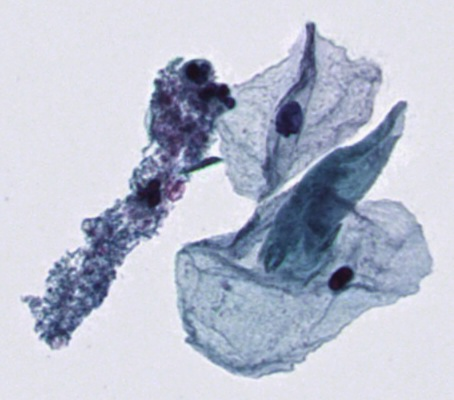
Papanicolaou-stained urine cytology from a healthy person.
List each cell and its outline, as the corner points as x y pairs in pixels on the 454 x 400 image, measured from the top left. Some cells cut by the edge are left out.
- [373 60 351 60 340 45 323 38 313 24 308 24 283 62 233 88 218 84 215 126 226 171 236 192 246 198 261 200 282 187 314 160 356 135 373 116 373 100 383 78 380 68]: superficial squamous epithelial cell
- [405 102 397 104 385 122 368 137 351 148 336 150 314 165 281 198 273 227 248 265 255 280 298 296 319 294 330 289 333 274 340 261 338 234 343 223 371 190 379 172 386 165 393 146 403 131 407 113]: superficial squamous epithelial cell
- [411 212 395 200 354 202 339 192 303 179 274 203 273 219 265 229 250 223 237 234 221 234 185 244 175 258 177 308 185 340 193 350 238 376 264 378 269 374 291 371 309 354 341 334 363 312 388 306 418 293 424 278 433 268 433 260 421 225]: superficial squamous epithelial cell
Cells identified: 3 superficial squamous cells.